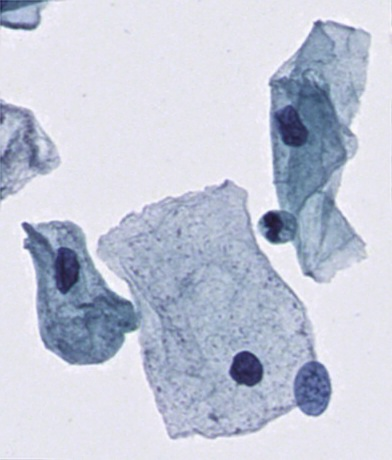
Touching or overlapping cells in a urine cytology slide.
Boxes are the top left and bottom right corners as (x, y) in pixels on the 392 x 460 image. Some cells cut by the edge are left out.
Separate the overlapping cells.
3 superficial squamous cells.
Superficial squamous cells: (270, 19), (372, 284); (22, 220), (136, 364); (96, 180), (316, 440)